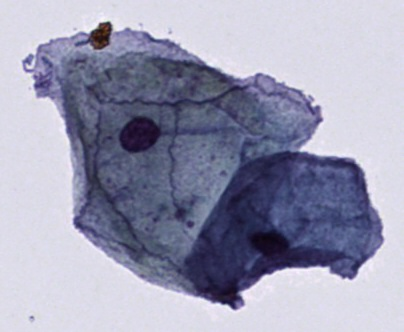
Touching or overlapping cells in a urine cytology slide.
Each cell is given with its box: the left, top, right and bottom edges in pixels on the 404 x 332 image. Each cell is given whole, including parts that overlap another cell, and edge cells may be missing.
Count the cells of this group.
Cells identified: 2 superficial squamous cells.
1. Superficial squamous epithelial cell: left=34, top=30, right=322, bottom=308
2. Superficial squamous epithelial cell: left=186, top=152, right=383, bottom=308